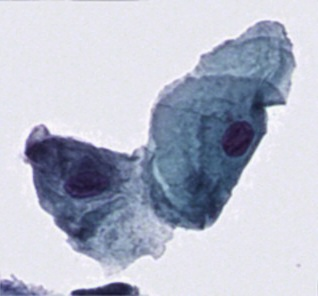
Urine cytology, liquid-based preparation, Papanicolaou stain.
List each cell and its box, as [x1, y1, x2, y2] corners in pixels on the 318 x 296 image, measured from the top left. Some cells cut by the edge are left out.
1. Superficial squamous epithelial cell: [159, 19, 296, 120]
2. Superficial squamous epithelial cell: [143, 74, 270, 230]
3. Superficial squamous epithelial cell: [26, 136, 177, 276]
Cells identified: 3 superficial squamous cells.